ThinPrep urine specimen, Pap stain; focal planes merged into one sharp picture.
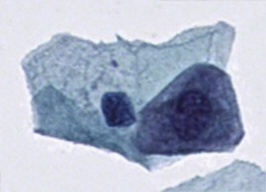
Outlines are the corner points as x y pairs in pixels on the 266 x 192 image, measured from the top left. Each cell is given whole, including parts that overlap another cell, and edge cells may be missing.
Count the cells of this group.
In this view: 2 superficial squamous cells.
- [234 28 225 22 189 28 160 46 139 40 115 40 99 44 67 34 53 36 48 43 29 52 23 60 31 93 34 130 43 136 63 138 75 144 95 146 122 154 150 170 167 165 177 156 203 151 207 146 207 133 219 117 213 103 214 98 219 94 232 93 231 80 223 68 229 60 235 39]: superficial squamous epithelial cell
- [223 68 212 64 193 64 168 83 145 106 135 127 135 149 141 157 171 160 177 156 189 156 199 152 230 152 243 140 245 126 231 79]: superficial squamous epithelial cell